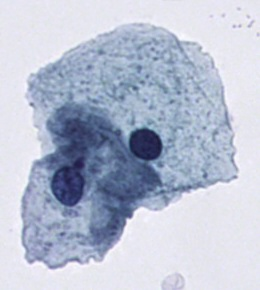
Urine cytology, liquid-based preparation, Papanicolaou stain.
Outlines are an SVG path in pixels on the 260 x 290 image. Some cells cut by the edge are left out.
1. Superficial squamous cell: d="M129 23L70 49L58 61L32 74L28 81V103L34 110V122L45 132L56 152L70 161L86 164L98 177V199L103 207L132 211L137 206L144 205L147 209L160 211L175 202L180 195L193 189H204L216 183L232 181L237 177L238 167L234 160L232 139L234 132L224 101L222 81L212 57L202 46L194 41H182L162 27L146 23Z"
2. Superficial squamous cell: d="M79 103L62 107L56 115L52 130V149L35 161L22 198V245L26 261L44 263L52 269H60L69 263H97L106 257L123 233L124 225L131 214L140 207L156 183L154 169L130 153L124 137L110 117L94 107Z"
Cells identified: 2 superficial squamous cells.